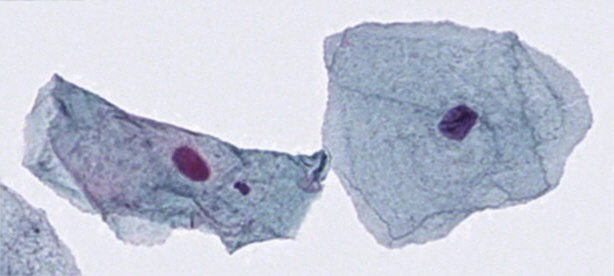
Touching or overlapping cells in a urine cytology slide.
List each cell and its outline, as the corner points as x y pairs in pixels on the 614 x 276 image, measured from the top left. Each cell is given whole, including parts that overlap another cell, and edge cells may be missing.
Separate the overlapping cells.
Cells identified: 2 superficial squamous cells.
1. Superficial squamous cell: [568 69 541 51 521 42 513 32 466 28 445 20 389 24 365 22 328 36 323 44 323 56 329 73 329 96 321 138 329 164 351 196 357 216 369 234 380 245 393 250 409 244 425 244 447 236 463 218 473 212 525 204 554 189 563 176 569 152 593 122 589 100]
2. Superficial squamous cell: [23 130 23 168 82 211 100 215 119 239 135 246 161 246 174 230 205 230 217 234 230 252 263 240 293 238 301 228 301 222 312 204 323 194 323 180 333 166 330 154 325 150 305 156 271 150 245 150 215 136 141 118 119 110 101 97 59 76 53 76 37 94]